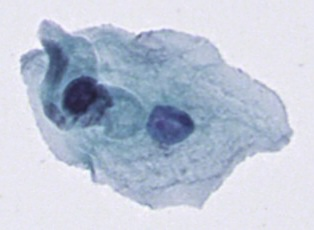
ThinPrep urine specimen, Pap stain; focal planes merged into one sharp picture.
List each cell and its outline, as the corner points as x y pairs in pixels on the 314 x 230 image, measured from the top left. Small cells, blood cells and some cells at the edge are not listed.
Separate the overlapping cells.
2 superficial squamous cells.
- [40 20 37 35 47 56 47 68 40 81 38 94 44 111 59 129 101 127 107 137 114 139 132 135 148 125 147 114 140 100 126 91 102 85 98 81 98 60 91 44 83 38 67 36 63 26 49 17]: superficial squamous cell
- [19 62 21 78 28 87 29 103 36 116 37 129 55 159 79 172 89 173 96 187 110 189 147 209 200 209 243 160 255 154 282 151 293 136 283 100 269 85 261 83 245 70 222 62 208 40 171 29 132 35 112 25 59 38 44 49 32 49 22 56]: superficial squamous cell